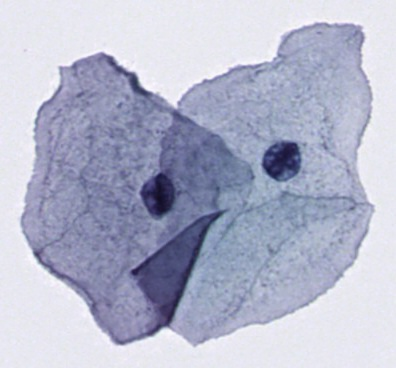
ThinPrep urine specimen, Pap stain; focal planes merged into one sharp picture.
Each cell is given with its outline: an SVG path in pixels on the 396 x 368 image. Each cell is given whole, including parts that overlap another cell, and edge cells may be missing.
Superficial squamous epithelial cell at d="M96 54L64 66L60 72L57 91L41 105L36 114L34 170L26 190V203L20 225L41 267L83 298L96 324L111 341L119 346H127L151 337L170 324L207 236L214 228L225 225L240 214L250 199L252 174L218 134L204 129L176 111L170 102L146 90L134 72L122 68L108 54Z"
Superficial squamous epithelial cell at d="M357 25L320 22L286 32L278 44L274 60L232 68L218 77L198 83L181 98L160 142V174L147 186L146 200L158 213L180 219L182 227L140 264L132 278L136 288L148 300L162 323L184 336L190 344H202L248 324H264L286 316L332 288L353 265L374 214V209L364 194L356 163L372 106L370 84L362 68L364 31Z"
In this view: 2 superficial squamous cells.